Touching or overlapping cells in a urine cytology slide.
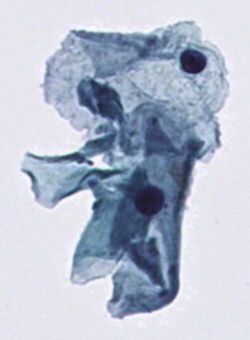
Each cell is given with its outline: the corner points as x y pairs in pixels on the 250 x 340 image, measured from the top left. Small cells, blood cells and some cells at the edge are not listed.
- [197 24 180 22 149 34 73 30 66 35 60 49 47 60 43 97 75 130 85 134 87 144 83 150 91 156 97 156 109 147 117 146 133 158 147 154 185 154 194 160 209 160 221 146 217 114 227 100 229 81 224 58 215 45 202 38]: superficial squamous epithelial cell
- [167 104 152 102 143 105 126 117 121 129 122 141 131 134 137 134 142 138 145 151 142 162 123 184 121 199 109 231 109 246 121 262 113 270 113 292 107 303 107 310 113 318 155 312 170 304 179 292 183 213 193 185 195 164 199 160 211 157 211 153 201 142 186 137 181 132 181 114]: superficial squamous epithelial cell
Cells identified: 2 superficial squamous cells.